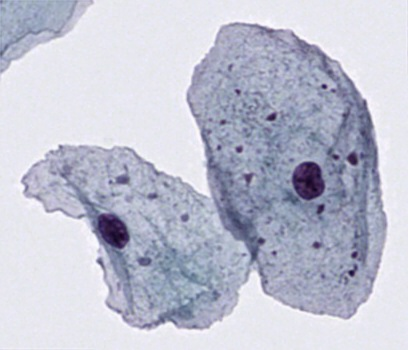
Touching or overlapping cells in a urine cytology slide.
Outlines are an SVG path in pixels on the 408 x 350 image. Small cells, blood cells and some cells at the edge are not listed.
1. Superficial squamous cell: d="M222 25L213 48L196 65L186 94V101L200 130L208 188L216 201L225 228L250 247L255 269L260 276V287L266 295L301 311L350 319L372 295L388 231V220L382 208L376 137L366 102L338 61L316 46L302 41L291 30L272 29L253 23Z"
2. Superficial squamous cell: d="M25 175L22 191L26 197L38 200L50 213H62L74 219H83L89 225L102 246L98 253V263L108 287L106 303L113 311L120 313L130 327L147 331L163 323H174L182 329L203 331L229 314L237 304L241 287L248 281L256 265L259 241L256 227L250 217L232 204L220 203L180 177L158 170L130 147L102 149L92 145H64L48 153Z"
In this view: 2 superficial squamous cells.